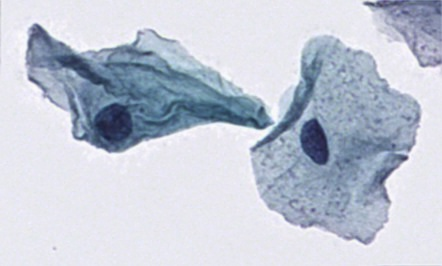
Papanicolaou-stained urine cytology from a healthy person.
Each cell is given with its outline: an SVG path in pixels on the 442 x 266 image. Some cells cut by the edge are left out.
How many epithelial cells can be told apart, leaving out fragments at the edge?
In this view: 2 superficial squamous cells.
1. Superficial squamous epithelial cell: d="M29 29L25 52L27 79L38 86L49 101L71 114V132L75 138L109 153H121L140 141L206 123H229L265 131L273 125L267 105L259 98L245 94L217 71L195 61L178 42L157 35L153 29L140 30L129 45H117L100 51L71 49L55 40L40 25H33Z"
2. Superficial squamous epithelial cell: d="M319 35L309 39L301 51V81L283 99L282 121L251 151L255 183L266 206L281 213L293 225L318 227L345 239L371 245L389 217L391 199L385 187L387 177L404 162L414 147L421 121V109L411 95L395 91L378 74L375 60L363 50L351 49L331 35Z"